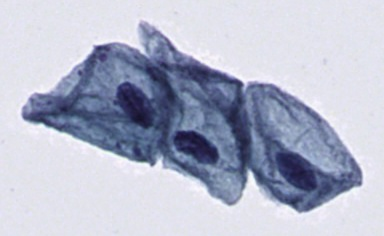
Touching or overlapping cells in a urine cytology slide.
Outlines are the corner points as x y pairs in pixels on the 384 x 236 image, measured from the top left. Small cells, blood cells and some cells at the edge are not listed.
1. Superficial squamous epithelial cell: [22 108 22 114 28 122 64 132 135 162 158 164 168 144 168 138 178 124 182 102 166 68 146 58 134 47 122 42 112 42 96 46 90 56 80 66 76 66 52 92 31 95]
2. Superficial squamous epithelial cell: [140 22 138 39 142 50 148 54 158 73 156 109 162 126 163 164 168 170 202 182 210 194 229 206 238 204 246 184 252 150 252 127 244 109 243 82 182 53 162 32 147 22]
3. Superficial squamous epithelial cell: [245 88 242 102 234 116 234 129 240 142 244 164 252 170 258 186 268 200 285 204 296 212 309 212 361 184 362 170 337 133 317 112 282 88 268 82 252 82]
In this view: 3 superficial squamous cells.